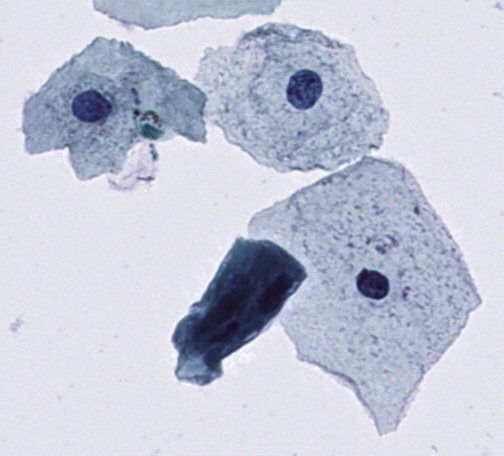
ThinPrep urine specimen, Pap stain; focal planes merged into one sharp picture.
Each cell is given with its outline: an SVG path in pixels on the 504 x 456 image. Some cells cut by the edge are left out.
- d="M204 52L195 81L204 95L202 116L205 122L222 132L230 143L246 151L262 166H268L276 172L334 170L368 156L382 146L390 117L375 84L358 65V58L352 46L317 30L286 22H274L256 27L240 37L234 46H218Z": superficial squamous epithelial cell
- d="M22 108V134L27 153L64 150L68 154L73 170L82 180L115 174L123 169L128 160V152L140 140L155 142L172 136H184L192 142H202L206 137V126L202 120L204 96L197 87L174 71L154 62L146 54L138 52L132 44L105 36L91 41L84 50L55 71Z": superficial squamous epithelial cell
- d="M370 156L256 212L248 222V234L256 245L262 290L278 300L280 322L294 342L298 357L350 388L371 415L377 430L382 434H390L403 420L425 374L452 346L468 322L470 312L480 304V296L458 244L424 198L417 179L391 159Z": superficial squamous epithelial cell
- d="M296 258L270 241L240 238L235 241L206 288L203 299L189 309L174 328L172 346L178 350L174 373L180 381L198 386L212 383L222 376V361L226 356L252 341L274 322L289 298L304 282V266Z": superficial squamous epithelial cell
Cells identified: 4 superficial squamous cells.